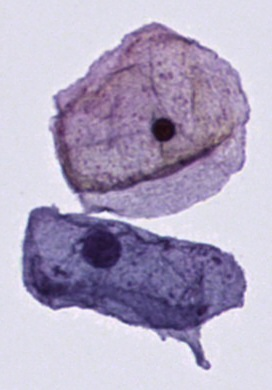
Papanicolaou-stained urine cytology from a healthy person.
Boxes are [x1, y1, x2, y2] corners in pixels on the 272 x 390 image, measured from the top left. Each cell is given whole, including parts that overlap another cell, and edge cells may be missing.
Superficial squamous cells: [49, 23, 250, 219]; [22, 207, 246, 367]
In this view: 2 superficial squamous cells.